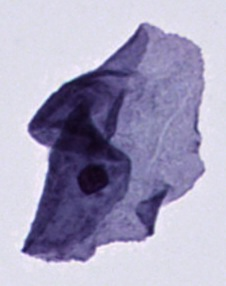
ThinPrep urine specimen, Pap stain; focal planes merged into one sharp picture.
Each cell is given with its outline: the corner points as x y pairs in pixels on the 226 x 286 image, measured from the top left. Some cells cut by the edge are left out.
Superficial squamous cell at [193 41 180 35 165 33 155 25 145 23 111 59 93 72 85 73 59 87 35 113 27 125 27 131 34 140 51 148 51 164 39 211 24 243 23 251 26 255 46 261 88 261 94 255 97 245 113 241 145 240 154 233 157 213 161 207 187 193 204 174 205 165 199 153 203 140 197 127 197 117 205 87 205 64 200 48]
Superficial squamous cell at [82 96 63 123 51 150 39 209 22 250 27 259 51 261 61 265 92 261 97 250 101 222 131 187 133 169 130 153 106 138 97 126 90 101]
Cells identified: 2 superficial squamous cells.